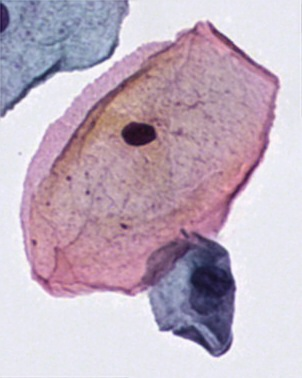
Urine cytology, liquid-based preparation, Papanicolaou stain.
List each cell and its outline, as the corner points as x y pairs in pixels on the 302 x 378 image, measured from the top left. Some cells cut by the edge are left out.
Superficial squamous cell at [211 21 201 20 188 29 179 31 171 41 145 43 116 62 111 69 88 84 43 135 25 173 19 219 29 273 35 282 54 297 81 297 99 291 136 297 164 282 191 252 213 242 225 227 233 203 248 187 253 173 267 153 281 81 276 74 250 58 243 49 225 37]
Superficial squamous cell at [175 239 154 250 147 263 149 302 157 326 161 331 193 341 210 355 223 357 233 343 233 315 237 291 229 253 224 246 215 241 205 241 199 237]
Cells identified: 2 superficial squamous cells.